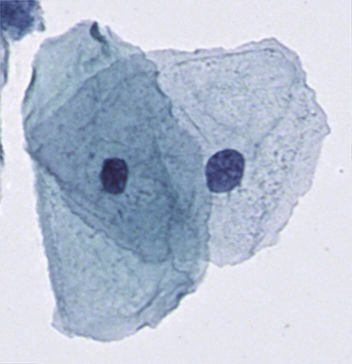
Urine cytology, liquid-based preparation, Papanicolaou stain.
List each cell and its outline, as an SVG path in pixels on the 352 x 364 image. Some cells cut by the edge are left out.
Superficial squamous cell at d="M330 125L312 88L306 82L300 59L276 39L266 38L230 50H156L147 54L132 52L124 55L98 72L86 76L56 110L38 122L28 135V149L35 162L57 181L65 200L81 220L114 243L144 258H202L217 266H235L254 256L258 250L275 245L296 202L312 188L320 146L330 131Z"
Superficial squamous cell at d="M92 19L71 23L37 44L19 108L20 127L33 183L35 217L45 260V283L51 324L55 332L61 335L84 337L103 344H120L128 337L139 335L160 322L174 304L190 293L204 277L211 254L212 203L198 145L173 116L169 101L156 83L149 55L136 44L112 33L102 22Z"
Cells identified: 2 superficial squamous cells.